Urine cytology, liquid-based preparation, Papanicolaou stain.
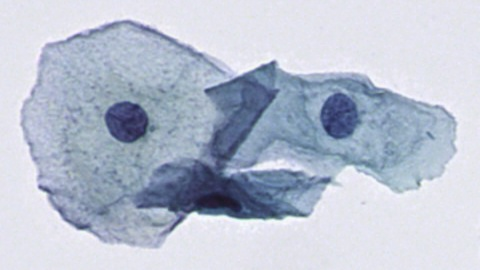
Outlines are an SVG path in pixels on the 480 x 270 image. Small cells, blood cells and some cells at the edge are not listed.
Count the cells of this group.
In this view: 3 superficial squamous cells.
1. Superficial squamous epithelial cell: d="M48 44L42 49L38 60L36 84L20 112L23 137L38 170L39 188L46 193L49 203L59 216L72 227L88 231L105 243H126L145 249H157L170 231L194 211L204 186L218 176L238 153L256 121L270 105L272 91L249 75L235 77L231 68L216 57L198 52L156 28L128 19L106 23L101 27L76 33L64 41Z"
2. Superficial squamous epithelial cell: d="M208 91V97L220 113V121L206 155V164L216 171H238L262 163H276L323 179H334L350 165L376 178L396 193H409L427 180L440 176L456 151V121L444 107L402 97L394 91L380 89L362 73L292 75L283 72L276 63H268Z"
3. Superficial squamous epithelial cell: d="M133 201L144 209L201 215L215 220H301L311 217L320 197L337 181L343 163L315 168L286 164L264 165L233 172L191 157L173 156L159 164L154 177Z"